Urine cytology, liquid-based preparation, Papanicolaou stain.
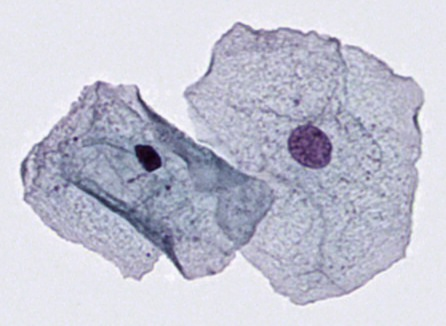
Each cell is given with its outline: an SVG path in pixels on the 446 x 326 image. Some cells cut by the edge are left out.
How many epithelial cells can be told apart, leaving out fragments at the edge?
Cells identified: 2 superficial squamous cells.
- d="M235 23L212 47L208 71L200 80L185 89L183 96L189 106L191 125L199 141V153L195 161L197 179L201 185L215 193L213 215L222 234L254 268L266 276L278 294L295 305H308L349 294L401 260L411 239V211L419 181L417 161L421 156V129L417 117L425 102L423 89L411 77L397 75L386 62L359 46L346 45L331 35L316 31L306 33L289 27L261 31L245 23Z": superficial squamous epithelial cell
- d="M87 85L67 115L29 151L21 163L23 198L29 207L57 234L91 248L112 261L131 279L146 275L162 255L172 260L186 279H202L226 270L269 211L273 194L268 186L259 179L239 173L215 152L155 112L146 104L137 85H113L105 81Z": superficial squamous epithelial cell